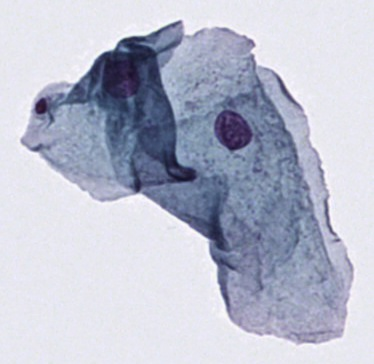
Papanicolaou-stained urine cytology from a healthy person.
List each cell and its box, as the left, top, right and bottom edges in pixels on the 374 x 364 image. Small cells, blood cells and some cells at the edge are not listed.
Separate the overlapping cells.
Cells identified: 2 superficial squamous cells.
Superficial squamous cells: left=21, top=22, right=184, bottom=202; left=131, top=28, right=353, bottom=344